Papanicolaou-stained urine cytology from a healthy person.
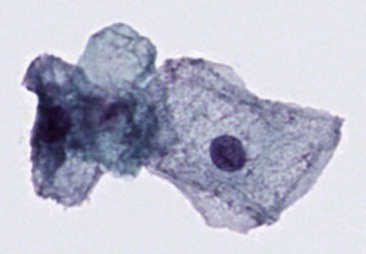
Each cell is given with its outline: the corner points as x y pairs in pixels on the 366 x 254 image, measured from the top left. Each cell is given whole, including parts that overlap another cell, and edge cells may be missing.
- [111 23 91 36 79 61 79 70 85 85 75 107 75 148 83 157 95 161 110 174 121 179 133 179 165 148 169 139 167 90 156 73 155 45 129 26]: superficial squamous epithelial cell
- [44 53 34 59 23 77 25 88 39 99 29 139 31 181 38 196 53 199 67 207 75 207 88 198 105 172 99 158 99 132 105 100 79 68]: superficial squamous epithelial cell
- [165 61 143 88 143 165 146 170 180 189 205 223 211 227 247 233 256 227 276 223 289 205 307 193 324 170 341 141 342 119 325 111 285 101 260 99 248 90 236 72 222 63 198 57 176 57]: superficial squamous epithelial cell
Cells identified: 3 superficial squamous cells.